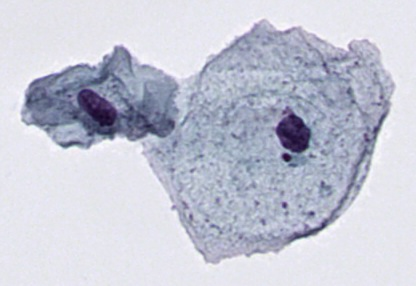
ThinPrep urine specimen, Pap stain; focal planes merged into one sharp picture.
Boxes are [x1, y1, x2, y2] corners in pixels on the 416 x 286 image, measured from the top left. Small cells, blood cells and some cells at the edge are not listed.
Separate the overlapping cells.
Cells identified: 2 superficial squamous cells.
1. Superficial squamous cell: [20, 45, 180, 149]
2. Superficial squamous cell: [142, 19, 394, 265]